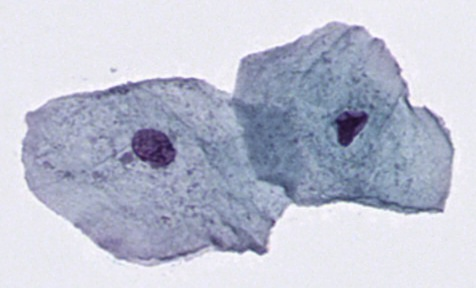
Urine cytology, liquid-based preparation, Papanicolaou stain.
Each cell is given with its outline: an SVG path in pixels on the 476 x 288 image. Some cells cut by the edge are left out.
1. Superficial squamous cell: d="M241 60L234 85L232 106L244 132L252 170L262 181L284 188L289 199L300 206L353 202L400 214H438L444 210L452 182L454 144L444 121L431 110L409 104L408 87L400 73V67L380 38L372 37L362 26L330 22L285 46L262 50Z"
2. Superficial squamous cell: d="M27 114L28 132L22 144L24 179L33 194L115 258L142 266H159L173 260H191L212 250L256 252L260 255L268 253V241L275 222L293 202L308 173V162L300 146L296 123L289 112L275 106L240 100L198 78H151L119 84L96 92L70 94L55 98Z"
In this view: 2 superficial squamous cells.